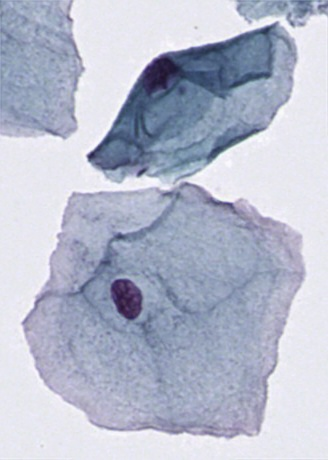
Urine cytology, liquid-based preparation, Papanicolaou stain.
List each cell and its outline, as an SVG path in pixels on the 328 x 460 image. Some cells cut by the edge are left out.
Superficial squamous cell at d="M295 42L282 25L272 24L217 44L194 46L181 52L161 54L145 68L111 128L88 155V162L114 184H121L132 178H150L170 184L202 170L224 151L265 129L290 98L293 88L292 72L298 60Z"
Superficial squamous cell at d="M70 194L64 208L58 242L50 257L48 282L38 292L35 303L22 322L36 369L44 383L60 398L78 406L95 426L116 432L160 430L168 434H205L220 438L260 434L268 398V377L278 363V341L286 326L290 304L306 276L302 260V238L299 233L288 225L260 216L246 200H237L230 204L221 202L202 186L192 182H180L168 192L158 188H140L125 192Z"
2 superficial squamous cells.